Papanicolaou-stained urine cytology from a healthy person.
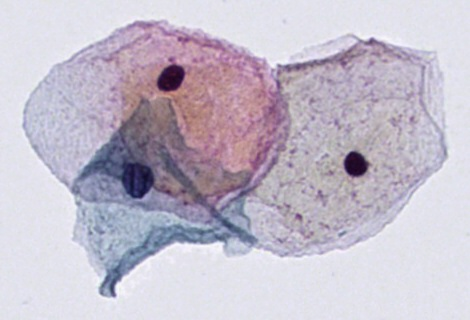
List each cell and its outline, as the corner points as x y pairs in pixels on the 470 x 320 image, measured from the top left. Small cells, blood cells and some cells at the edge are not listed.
1. Superficial squamous cell: [30 96 23 112 23 129 28 142 46 167 78 199 89 202 141 202 152 194 162 194 174 200 184 211 194 204 203 204 217 212 227 201 245 194 277 162 291 130 289 106 277 84 277 78 263 58 223 38 209 36 193 28 174 26 165 20 128 24 79 50 72 58 50 69]
2. Superficial squamous cell: [443 72 433 52 413 50 373 38 359 40 349 34 323 45 312 56 285 64 272 72 271 90 259 118 236 142 233 160 230 164 225 165 215 154 191 145 176 124 161 124 148 110 141 114 138 121 138 147 142 152 159 152 164 155 178 180 205 200 224 197 225 201 219 207 221 213 234 220 256 248 287 258 346 250 382 231 407 204 417 188 446 161]
3. Superficial squamous cell: [163 100 149 102 130 116 71 184 77 201 73 236 75 241 87 250 93 270 101 277 99 291 106 298 114 297 119 282 128 271 169 244 237 242 247 250 253 246 249 234 232 217 232 211 248 184 248 177 229 171 215 157 191 146 179 130 171 106]
Cells identified: 3 superficial squamous cells.